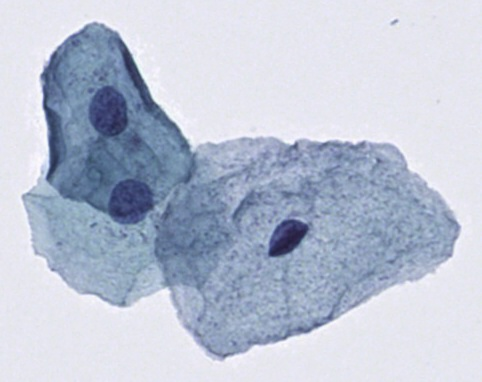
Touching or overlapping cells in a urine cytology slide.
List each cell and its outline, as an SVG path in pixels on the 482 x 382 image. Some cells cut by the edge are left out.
1. Superficial squamous epithelial cell: d="M90 23L61 43L41 74L43 109L49 125L51 152L45 181L54 192L71 203L87 206L116 219H128L145 207L163 203L178 186L186 182L191 176L193 157L190 147L176 125L152 101L121 37L101 23Z"
2. Superficial squamous epithelial cell: d="M167 118H162L152 131L139 124H132L115 133L98 136L79 153L53 163L42 181L24 195L23 204L31 229V246L38 255L47 259L49 268L61 275L76 292L97 295L115 307H131L139 299L165 287L202 284L215 271L237 237V207L231 202L221 182L200 175L194 150L190 149L176 126Z"
3. Superficial squamous epithelial cell: d="M153 241V253L163 279L171 290V301L181 325L210 358L223 361L231 355L243 354L255 345H270L288 337L311 332L325 323H331L390 286L419 281L452 255L453 245L461 228L443 197L427 187L420 176L408 170L404 157L394 145L369 141L346 143L299 139L295 145H285L273 137H245L224 143H203L194 149L191 176L181 185L161 215Z"
In this view: 3 superficial squamous cells.